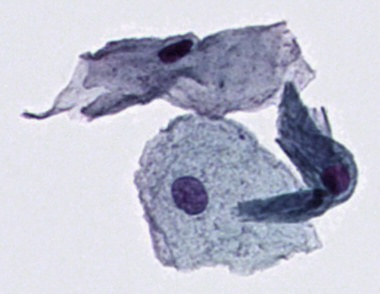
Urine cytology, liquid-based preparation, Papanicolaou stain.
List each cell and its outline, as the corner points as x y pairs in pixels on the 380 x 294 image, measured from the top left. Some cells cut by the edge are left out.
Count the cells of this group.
In this view: 4 superficial squamous cells.
- [317 74 307 62 295 35 284 19 252 28 229 27 177 42 123 67 96 90 86 114 97 118 111 111 164 99 195 115 224 120 231 112 252 108 264 109 293 101 310 88]: superficial squamous epithelial cell
- [207 45 196 33 190 32 155 39 128 38 83 53 79 56 71 80 60 98 44 111 24 112 24 115 33 120 46 121 72 111 85 110 91 119 151 105 174 89 192 85 199 79 208 64]: superficial squamous epithelial cell
- [292 77 283 88 276 114 276 141 288 159 298 167 304 183 311 188 326 191 339 205 351 197 358 184 356 160 346 147 332 138 324 112 320 109 308 109 300 97 301 85]: superficial squamous epithelial cell
- [141 153 140 165 134 174 134 185 150 229 155 257 165 266 194 271 212 265 224 265 233 274 248 277 300 253 318 251 321 247 320 237 311 222 327 212 336 201 328 191 299 189 298 179 291 168 262 146 256 135 240 123 231 119 212 119 190 113 179 115 157 136 152 137]: superficial squamous epithelial cell